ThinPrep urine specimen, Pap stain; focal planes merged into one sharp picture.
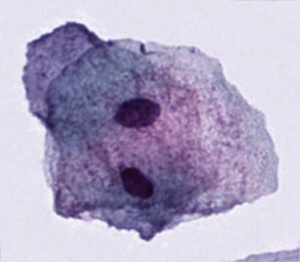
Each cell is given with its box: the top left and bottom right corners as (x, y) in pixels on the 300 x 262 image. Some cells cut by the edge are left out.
Superficial squamous epithelial cell at (23, 21), (223, 242)
Superficial squamous epithelial cell at (30, 39), (278, 233)
Cells identified: 2 superficial squamous cells.